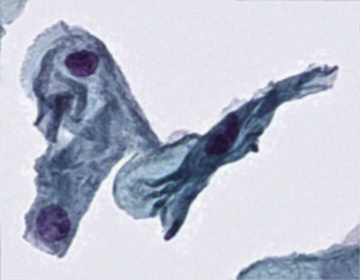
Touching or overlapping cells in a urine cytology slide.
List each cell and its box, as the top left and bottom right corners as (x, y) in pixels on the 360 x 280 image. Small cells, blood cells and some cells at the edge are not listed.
Superficial squamous epithelial cell at (20, 21), (170, 152)
Superficial squamous epithelial cell at (144, 67), (337, 243)
Superficial squamous epithelial cell at (24, 91), (151, 260)
Superficial squamous epithelial cell at (112, 111), (240, 219)
4 superficial squamous cells.